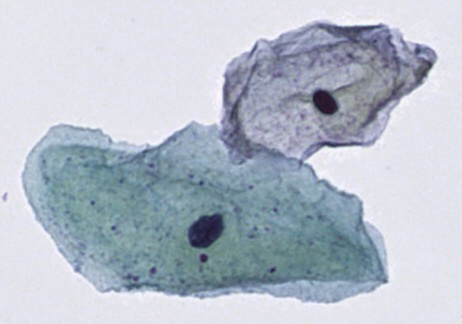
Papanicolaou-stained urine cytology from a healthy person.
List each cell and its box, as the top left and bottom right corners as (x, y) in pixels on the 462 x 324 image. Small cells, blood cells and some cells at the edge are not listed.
Superficial squamous cells: (221, 20), (437, 162); (23, 122), (389, 304)
2 superficial squamous cells.